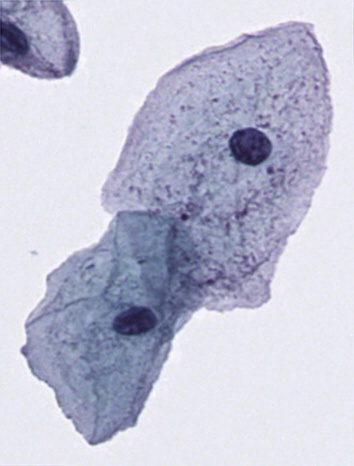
ThinPrep urine specimen, Pap stain; focal planes merged into one sharp picture.
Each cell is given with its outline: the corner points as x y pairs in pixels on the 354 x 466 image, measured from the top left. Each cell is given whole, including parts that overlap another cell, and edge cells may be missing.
Superficial squamous epithelial cell at [312 25 280 23 250 35 240 34 231 42 187 58 159 77 129 128 122 155 101 190 100 201 103 209 116 216 125 230 141 268 151 318 159 333 165 337 171 337 187 328 204 310 228 310 242 304 248 304 255 309 270 297 273 277 284 248 315 197 328 164 328 140 333 126 330 73]
Superficial squamous epithelial cell at [167 215 144 211 117 213 103 239 91 247 75 251 68 260 51 271 47 277 45 297 25 321 27 340 22 347 22 354 31 373 53 388 58 405 87 443 101 445 119 432 134 426 169 357 175 333 205 303 207 269 188 230]
Cells identified: 2 superficial squamous cells.